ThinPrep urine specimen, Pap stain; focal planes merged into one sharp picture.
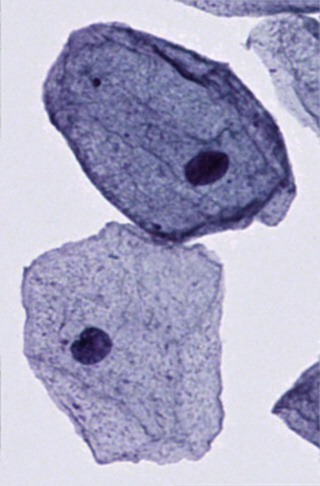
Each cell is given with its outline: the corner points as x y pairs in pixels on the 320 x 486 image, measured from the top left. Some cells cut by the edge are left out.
- [70 34 42 85 42 105 50 123 60 131 86 177 120 213 138 225 150 239 165 245 181 245 220 231 242 231 256 221 266 227 276 227 282 223 296 197 296 181 284 137 274 117 229 66 156 35 142 33 120 21 87 25]: superficial squamous cell
- [33 260 25 270 22 280 22 301 26 307 24 355 34 375 41 380 51 399 67 414 97 462 177 463 203 458 222 429 224 421 220 371 220 317 224 301 224 269 216 253 205 245 184 245 169 235 150 233 132 224 109 223 86 239 64 243]: superficial squamous cell
Cells identified: 2 superficial squamous cells.